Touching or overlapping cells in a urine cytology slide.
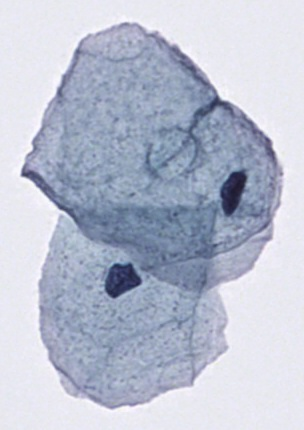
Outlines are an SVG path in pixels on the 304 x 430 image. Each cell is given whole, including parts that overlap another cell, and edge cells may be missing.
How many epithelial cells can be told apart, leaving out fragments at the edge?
2 superficial squamous cells.
- d="M84 37L74 51V57L58 91L45 111L41 127L22 165L23 176L38 185L49 200L66 212L82 235L94 243L118 245L127 249L139 266L163 281L189 291H205L247 272L254 265L263 246L274 235V215L282 199L284 173L270 139L239 108L228 101L220 100L205 72L160 33L146 30L136 23H120Z": superficial squamous cell
- d="M207 209L190 205L157 207L135 203H98L60 217L51 237L48 257L42 265L38 297L40 333L66 393L72 397L94 401L107 409L148 403L165 391L190 386L204 368L227 350L228 343L224 331L228 315L220 296L214 290L218 284L214 268V215Z": superficial squamous cell